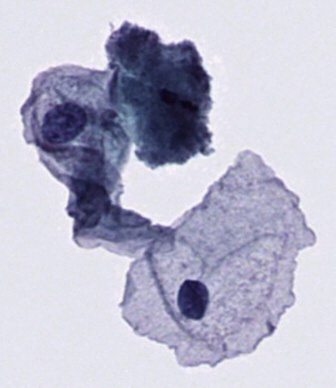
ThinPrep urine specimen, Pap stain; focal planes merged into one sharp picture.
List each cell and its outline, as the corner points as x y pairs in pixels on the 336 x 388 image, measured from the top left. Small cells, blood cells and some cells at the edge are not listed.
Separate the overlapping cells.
Cells identified: 2 superficial squamous cells.
Superficial squamous epithelial cell at [39 74 31 85 29 98 21 111 25 140 28 146 38 150 42 165 67 191 69 219 73 221 76 245 81 248 107 249 130 261 161 251 171 251 175 244 176 229 151 226 141 214 119 205 124 187 122 173 133 146 133 129 129 111 119 95 112 73 98 73 84 66 72 65 48 69]
Superficial squamous epithelial cell at [250 150 238 154 234 164 217 179 204 200 182 214 172 228 160 227 145 252 135 259 126 273 120 306 122 317 139 336 162 342 173 349 182 366 214 366 226 358 253 353 260 342 273 334 283 314 295 304 296 296 292 285 296 271 296 255 298 251 313 245 316 240 316 234 306 224 298 196 263 163 261 157]